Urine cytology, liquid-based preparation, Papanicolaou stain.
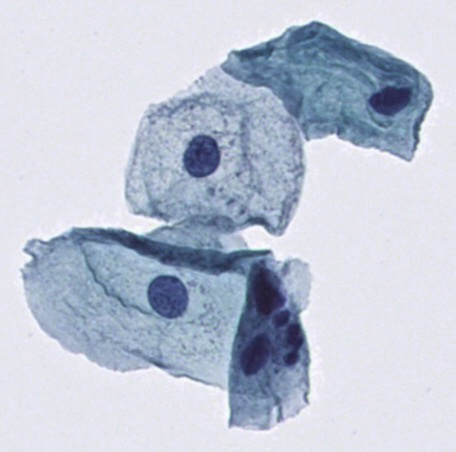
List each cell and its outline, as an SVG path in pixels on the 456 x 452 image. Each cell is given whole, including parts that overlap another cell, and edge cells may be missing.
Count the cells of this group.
Cells identified: 4 superficial squamous cells.
1. Superficial squamous epithelial cell: d="M229 54L224 70L242 82L252 86H264L276 94L287 111L296 118L307 139L320 140L335 134L356 146L384 150L406 162L415 157L420 128L431 106L434 91L427 77L414 66L404 63L386 50L350 40L324 23L312 22L288 28L282 36L262 42L254 48L234 50Z"
2. Superficial squamous epithelial cell: d="M148 108L140 120L124 175L126 205L132 213L207 236H230L249 226H261L274 236L283 235L298 207L306 175L304 134L296 114L300 101L296 94L281 92L268 83L254 80L224 64L206 72L200 80L178 95Z"
3. Superficial squamous epithelial cell: d="M286 289L280 276V266L270 252H253L248 249L240 236V230L227 217L210 212L187 217L173 226H162L148 236L116 228H74L52 240H40L35 243L30 253L32 258L22 271L24 291L31 312L43 330L67 350L78 352L100 366L118 372L154 366L176 378H192L213 386H230L235 371L252 367L258 361L270 324L284 308Z"
4. Superficial squamous epithelial cell: d="M250 286L246 308L240 316L232 348L228 383L230 424L234 428L270 430L278 422L295 416L310 400V348L300 312L281 303H268Z"